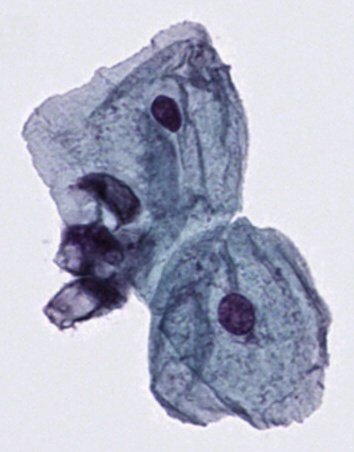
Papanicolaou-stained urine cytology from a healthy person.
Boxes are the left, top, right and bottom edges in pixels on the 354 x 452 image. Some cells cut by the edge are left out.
Superficial squamous cell at left=21, top=22, right=249, bottom=302
Superficial squamous cell at left=147, top=218, right=332, bottom=430
2 superficial squamous cells.